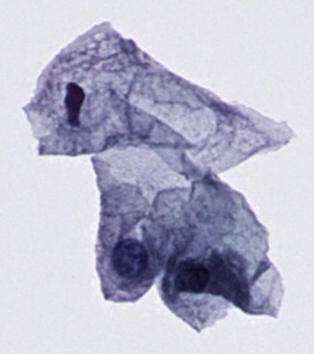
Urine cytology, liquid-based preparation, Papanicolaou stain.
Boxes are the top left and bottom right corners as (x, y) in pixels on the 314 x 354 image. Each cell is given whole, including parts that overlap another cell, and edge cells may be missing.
Superficial squamous cells: (25, 23), (293, 181); (91, 105), (206, 303); (145, 173), (283, 331)
3 superficial squamous cells.